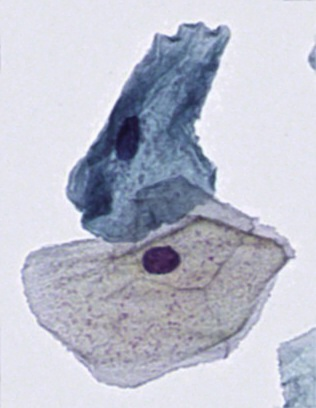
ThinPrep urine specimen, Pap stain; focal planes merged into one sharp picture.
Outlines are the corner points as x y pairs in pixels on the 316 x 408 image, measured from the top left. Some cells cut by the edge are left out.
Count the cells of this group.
Cells identified: 2 superficial squamous cells.
- [228 27 212 28 203 22 188 22 173 35 155 36 151 49 128 78 106 126 86 156 72 169 68 178 66 196 81 212 84 229 113 244 139 242 160 227 182 220 194 208 211 198 216 168 204 156 194 124 218 71 220 56 230 38]: superficial squamous cell
- [294 248 274 228 216 200 202 187 183 178 167 178 145 187 116 216 106 222 105 229 99 237 52 244 29 254 22 268 22 284 26 300 38 324 65 345 95 379 119 388 137 388 176 368 188 368 229 357 257 322 272 292 274 278 282 266 296 256]: superficial squamous cell